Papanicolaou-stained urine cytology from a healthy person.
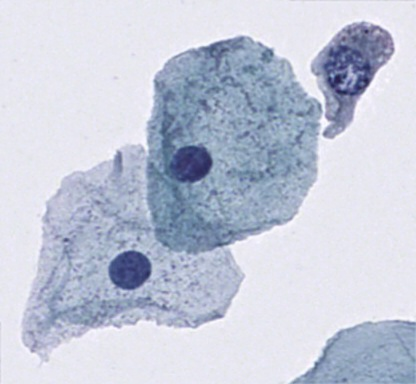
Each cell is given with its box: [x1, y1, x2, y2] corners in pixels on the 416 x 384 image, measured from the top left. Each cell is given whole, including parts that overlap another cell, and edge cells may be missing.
Superficial squamous cells: [310, 22, 394, 138]; [146, 36, 322, 254]; [22, 144, 244, 358]
3 superficial squamous cells.